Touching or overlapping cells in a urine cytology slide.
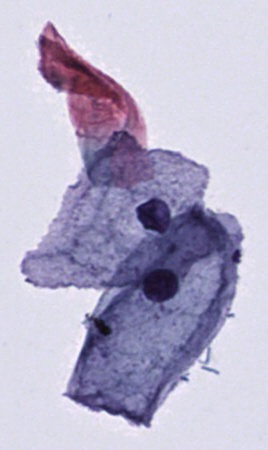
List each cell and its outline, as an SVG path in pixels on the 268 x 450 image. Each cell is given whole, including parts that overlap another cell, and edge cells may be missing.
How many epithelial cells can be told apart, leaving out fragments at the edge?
In this view: 3 superficial squamous cells.
1. Superficial squamous cell: d="M46 24L38 37V70L48 83L64 92L68 99V115L84 158L82 177L100 189L129 194L139 192L153 179L156 161L154 153L146 147V125L136 101L114 79L80 57L53 24Z"
2. Superficial squamous cell: d="M210 173L204 165L174 151H148L133 134L118 135L84 161L83 174L64 191L62 206L41 243L21 261L20 269L31 284L49 289L70 285L109 289L138 286L147 276L158 271L182 272L205 256L214 245L212 213L204 205V192L208 187Z"
3. Superficial squamous cell: d="M233 215L216 213L204 207L189 209L176 215L162 231L143 239L126 255L118 267L113 283L103 290L97 306L86 321V340L66 387L68 399L91 411L118 415L136 427L149 426L156 409L182 381L198 355L221 330L232 310L238 287V267L242 259L244 237L242 227Z"